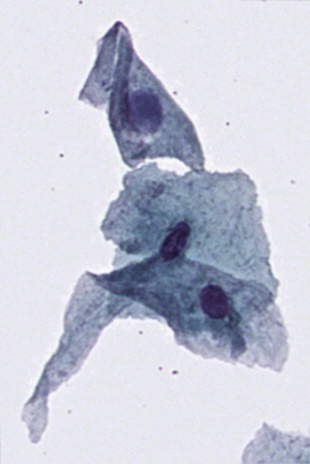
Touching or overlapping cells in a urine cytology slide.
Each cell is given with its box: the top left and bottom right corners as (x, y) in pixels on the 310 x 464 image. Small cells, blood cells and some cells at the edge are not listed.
Superficial squamous cell at (78, 22), (205, 176)
Superficial squamous cell at (105, 164), (279, 356)
Superficial squamous cell at (21, 249), (290, 442)
In this view: 3 superficial squamous cells.